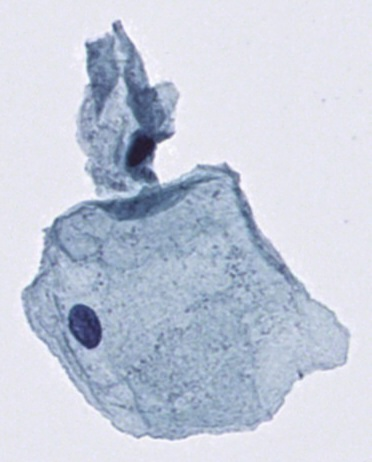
Papanicolaou-stained urine cytology from a healthy person.
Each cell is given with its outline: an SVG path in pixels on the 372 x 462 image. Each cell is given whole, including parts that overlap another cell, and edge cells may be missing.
1. Superficial squamous cell: d="M120 21H114L108 35L94 37L86 42L88 83L76 119V141L86 155V171L95 183L99 197L111 205L132 203L140 196L158 189V179L152 171V165L161 140L174 133V111L179 98L174 84L151 85L149 83L144 61Z"
2. Superficial squamous cell: d="M224 163L199 165L174 182L146 187L132 197H115L102 201L89 199L76 203L47 229L38 275L22 293V305L33 332L50 347L86 401L106 416L113 426L128 435L177 441L198 433L222 435L254 430L260 423L276 415L286 399V393L298 380L313 371L338 368L348 360V329L332 311L312 299L300 281L290 273L271 242L258 229L247 197L240 187L239 174Z"
In this view: 2 superficial squamous cells.